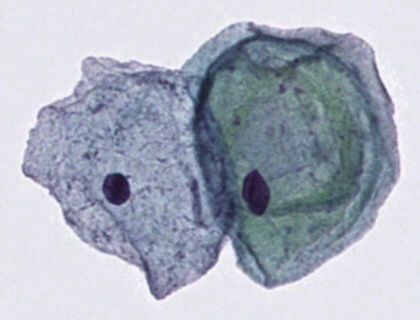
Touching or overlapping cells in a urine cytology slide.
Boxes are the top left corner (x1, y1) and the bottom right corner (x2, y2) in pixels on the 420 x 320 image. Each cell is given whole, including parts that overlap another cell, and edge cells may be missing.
- x1=180, y1=22, x2=400, y2=288: superficial squamous epithelial cell
- x1=22, y1=56, x2=240, y2=300: superficial squamous epithelial cell
Cells identified: 2 superficial squamous cells.